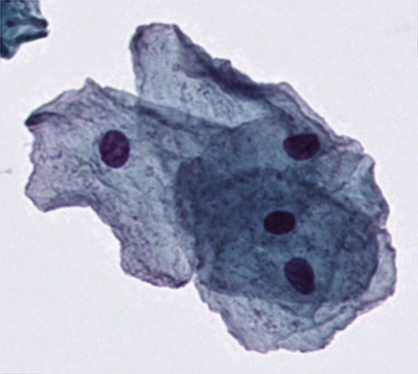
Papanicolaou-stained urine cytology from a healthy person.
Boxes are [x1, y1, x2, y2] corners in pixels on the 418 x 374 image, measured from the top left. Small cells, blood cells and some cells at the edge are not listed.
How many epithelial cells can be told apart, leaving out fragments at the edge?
Cells identified: 4 superficial squamous cells.
Superficial squamous epithelial cell at [129, 22, 366, 251]
Superficial squamous epithelial cell at [25, 79, 259, 289]
Superficial squamous epithelial cell at [192, 114, 391, 304]
Superficial squamous epithelial cell at [175, 164, 397, 353]